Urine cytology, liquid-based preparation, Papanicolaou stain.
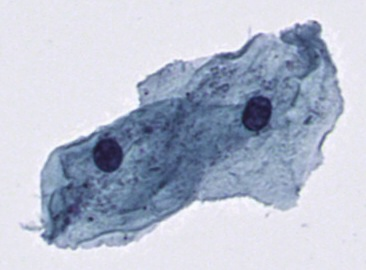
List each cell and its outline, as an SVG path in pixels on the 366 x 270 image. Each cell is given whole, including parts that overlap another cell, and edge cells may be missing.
Superficial squamous epithelial cell at d="M317 23L310 21L295 25L277 35L257 34L234 53H217L192 61H175L140 82L137 87V99L153 126L157 154L176 177L195 191L197 199L216 201L229 197H252L263 205L281 211H289L296 206L301 187L323 161L321 145L345 108L337 80V69L329 55V49L321 39V27Z"
Superficial squamous epithelial cell at d="M234 117L222 111H209L190 101H159L143 105L83 139L59 146L51 152L41 172V239L60 249L124 247L143 239L163 219L173 216L197 199L205 170L217 156L225 133L235 122Z"
Cells identified: 2 superficial squamous cells.